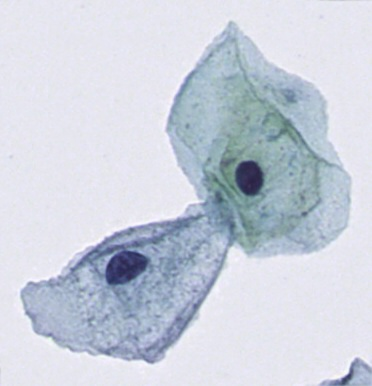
Touching or overlapping cells in a urine cytology slide.
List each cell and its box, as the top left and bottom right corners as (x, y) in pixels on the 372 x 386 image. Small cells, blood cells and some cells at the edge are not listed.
Superficial squamous cells: (166, 23), (352, 257); (22, 195), (238, 363)
Cells identified: 2 superficial squamous cells.